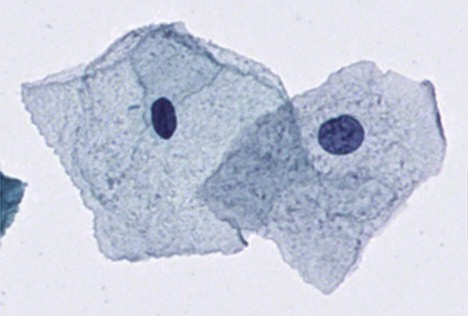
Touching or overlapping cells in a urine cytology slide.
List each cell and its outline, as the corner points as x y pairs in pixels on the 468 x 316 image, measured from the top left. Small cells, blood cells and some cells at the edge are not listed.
1. Superficial squamous cell: [20 86 20 97 35 126 82 194 84 204 94 213 94 238 100 252 112 260 142 262 148 258 190 254 237 254 245 248 246 234 262 230 280 198 310 175 310 159 302 139 299 118 280 78 266 65 192 36 182 22 161 22 128 31 92 62 66 68]
2. Superficial squamous cell: [368 60 354 62 337 70 324 83 289 99 268 116 262 116 246 126 202 193 207 206 215 215 242 232 258 232 280 248 282 258 305 281 324 294 332 294 347 275 357 268 370 240 404 210 414 190 439 173 446 153 446 136 442 130 433 84 428 80 410 80 396 72 380 72 375 63]
Cells identified: 2 superficial squamous cells.